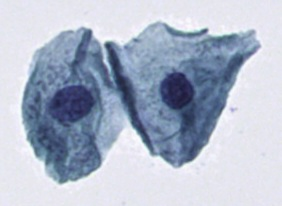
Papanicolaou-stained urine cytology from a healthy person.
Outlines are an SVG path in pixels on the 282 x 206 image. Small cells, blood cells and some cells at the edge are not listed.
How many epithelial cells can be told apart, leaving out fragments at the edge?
2 superficial squamous cells.
- d="M254 32L216 37L205 31H177L167 23L157 21L123 45L111 41L105 45V57L114 89L123 102L131 124L140 133L148 150L174 167L187 164L200 154L213 133L241 65L259 49V40Z": superficial squamous epithelial cell
- d="M87 27L64 31L35 51L23 95L21 114L27 139L35 155L44 163L49 177L57 183H70L81 179L101 165L123 131L133 102L132 87L123 75L115 73L107 64L100 43Z": superficial squamous epithelial cell